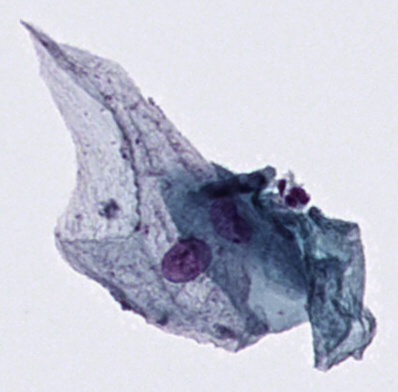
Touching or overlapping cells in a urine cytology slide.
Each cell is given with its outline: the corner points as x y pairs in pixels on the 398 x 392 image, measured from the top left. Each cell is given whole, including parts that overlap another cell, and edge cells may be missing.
1. Superficial squamous cell: [25 22 23 25 37 50 41 77 71 132 77 156 77 172 71 200 55 228 55 244 65 260 77 272 107 287 124 309 141 314 153 326 200 343 216 344 232 352 251 345 266 334 282 334 305 323 309 317 309 300 315 283 315 271 301 246 294 222 275 216 273 213 277 202 263 193 263 189 275 177 275 170 263 168 255 172 233 174 223 166 209 163 165 118 160 109 138 91 119 64 57 43 39 28]
2. Superficial squamous cell: [292 184 280 196 254 196 253 208 260 219 263 234 253 251 253 258 272 282 304 302 311 323 315 366 325 372 343 360 361 359 377 334 375 314 365 305 367 275 363 240 358 226 349 220 329 218 316 208 303 216 297 211 304 207 309 198 304 187]
Cells identified: 2 superficial squamous cells.